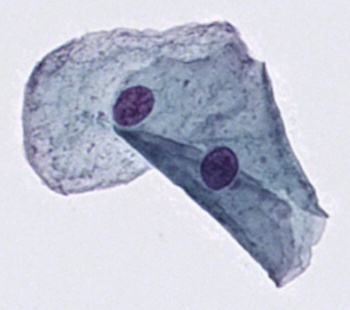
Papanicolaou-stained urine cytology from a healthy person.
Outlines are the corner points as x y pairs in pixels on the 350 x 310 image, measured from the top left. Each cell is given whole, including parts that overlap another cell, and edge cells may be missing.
Superficial squamous epithelial cell at [260 63 252 59 239 31 225 21 188 23 165 31 137 31 121 27 111 31 87 33 47 53 32 71 23 96 25 159 39 179 50 190 60 195 100 191 130 183 151 165 163 167 178 151 203 153 213 147 225 126 248 107 251 101 251 84]
Superficial squamous epithelial cell at [159 60 144 70 118 101 113 111 116 131 131 147 218 220 266 270 277 287 284 287 309 267 313 249 323 235 329 216 320 205 315 189 285 135 281 113 273 98 273 87 267 67 247 53 247 47 241 39 225 44 198 61]
2 superficial squamous cells.